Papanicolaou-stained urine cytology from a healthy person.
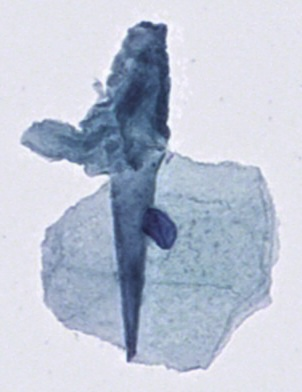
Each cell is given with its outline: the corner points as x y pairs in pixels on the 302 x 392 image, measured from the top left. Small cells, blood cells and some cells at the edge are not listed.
1. Superficial squamous cell: [167 24 139 20 127 29 108 64 106 84 98 100 85 114 85 125 81 130 70 129 56 117 47 115 35 121 26 130 23 142 39 151 69 155 84 162 84 171 94 175 111 172 106 169 107 167 134 169 156 159 170 142 168 97 171 63]
2. Superficial squamous cell: [136 142 131 146 127 163 111 176 109 185 70 207 45 230 41 246 43 301 63 326 119 346 124 350 129 363 165 366 177 372 206 368 223 350 241 322 257 310 267 308 271 303 272 270 281 248 275 206 263 174 257 167 232 161 205 164 181 154 167 152 161 145]
Cells identified: 2 superficial squamous cells.